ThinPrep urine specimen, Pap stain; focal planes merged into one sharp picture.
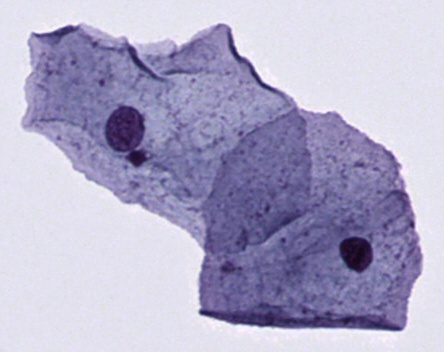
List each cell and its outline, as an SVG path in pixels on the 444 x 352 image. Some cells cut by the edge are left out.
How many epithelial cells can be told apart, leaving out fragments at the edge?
Cells identified: 2 superficial squamous cells.
1. Superficial squamous epithelial cell: d="M28 38L32 70L24 86L28 108L22 120V128L26 132L41 134L56 144L68 156L75 171L110 189L122 202L144 206L191 233L208 252L229 254L248 244L264 241L308 208L312 194V156L306 141L304 114L286 92L269 86L258 76L252 63L238 53L229 25L210 26L182 46L172 40L132 46L123 36H111L86 24L65 26L52 32L33 34Z"
2. Superficial squamous epithelial cell: d="M244 136L226 158L213 192L206 202V256L202 260L198 279V308L206 318L243 326L353 328L392 332L404 330L408 320V298L420 276L424 259L416 230V217L400 175V163L394 154L334 112L294 110Z"